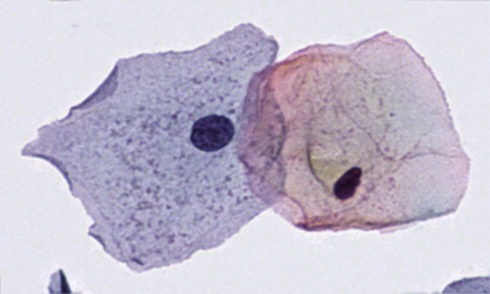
Touching or overlapping cells in a urine cytology slide.
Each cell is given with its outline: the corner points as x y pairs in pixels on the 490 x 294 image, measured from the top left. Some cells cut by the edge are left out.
- [403 39 383 31 349 45 307 45 255 73 247 89 239 120 237 155 245 167 249 189 265 207 271 207 281 218 305 231 396 231 401 227 443 217 455 211 468 186 471 161 459 143 442 86 423 57]: superficial squamous epithelial cell
- [257 25 243 23 190 51 147 53 117 61 108 77 90 96 75 105 63 118 41 127 36 139 23 148 23 153 28 157 40 157 55 165 92 218 93 224 89 229 91 237 100 242 112 258 125 263 129 269 150 271 171 263 183 262 195 251 216 247 236 234 263 209 275 206 285 192 287 117 279 96 279 73 276 65 279 47 276 41]: superficial squamous epithelial cell
2 superficial squamous cells.